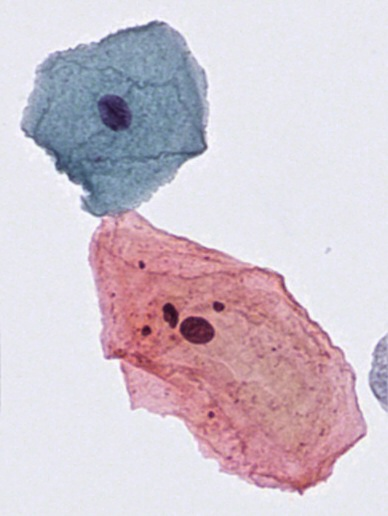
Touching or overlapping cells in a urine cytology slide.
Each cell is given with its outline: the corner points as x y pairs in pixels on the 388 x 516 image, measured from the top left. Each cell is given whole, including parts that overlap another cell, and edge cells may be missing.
Superficial squamous epithelial cell at [164 22 151 22 127 28 94 44 82 44 70 50 56 52 45 59 36 71 34 90 20 126 27 136 50 155 60 172 81 187 81 205 85 211 96 216 109 216 135 209 169 183 184 162 203 154 208 145 206 126 210 110 206 96 208 82 205 72 194 60 184 37]
Superficial squamous epithelial cell at [102 217 88 248 88 260 102 318 100 346 105 357 119 361 133 409 181 419 196 438 196 444 204 457 214 460 222 472 242 478 252 485 302 494 326 482 339 457 368 432 366 420 358 405 358 377 344 352 332 344 326 330 313 321 305 307 291 294 284 276 272 268 242 262 221 250 159 230 134 210 113 212]
2 superficial squamous cells.